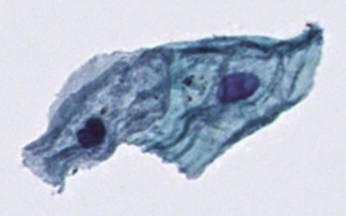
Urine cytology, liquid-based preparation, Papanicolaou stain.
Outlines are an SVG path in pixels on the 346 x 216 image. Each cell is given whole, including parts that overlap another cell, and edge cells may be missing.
1. Superficial squamous cell: d="M323 30L314 24L302 35L291 40H275L265 36H213L195 42H174L135 51L129 61L132 98L121 120V138L148 154L175 164L182 175L189 179L199 178L206 167L225 150L271 124L278 115L308 95L321 60Z"
2. Superficial squamous cell: d="M161 48L146 55L139 50L132 53L99 54L74 71L52 104L47 132L23 148L21 158L25 168L52 187L61 188L73 173L93 168L109 160L121 142L135 141L167 108L169 82Z"
In this view: 2 superficial squamous cells.